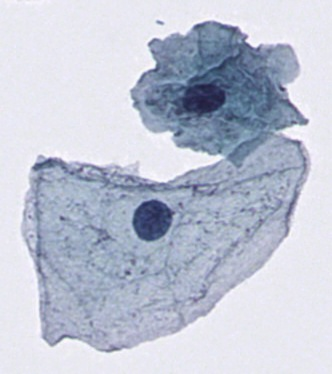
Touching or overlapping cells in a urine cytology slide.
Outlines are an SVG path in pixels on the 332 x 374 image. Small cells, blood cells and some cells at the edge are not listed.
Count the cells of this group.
2 superficial squamous cells.
- d="M152 41L148 47L156 58V65L140 77L130 93V99L139 111L145 127L154 133H169L176 145L240 161L276 131L303 127L306 124L305 117L292 105L286 91V85L298 77L300 71L296 53L288 44L270 43L252 47L240 30L232 25H220L213 21L199 24L188 35L175 33Z": superficial squamous epithelial cell
- d="M303 143L294 137L269 131L254 133L239 140L226 153V159L190 170L166 183L144 179L132 167H100L90 163H73L56 157H40L28 175L30 185L24 197L22 236L36 269L40 292V333L48 345H58L66 339H78L105 353L124 351L140 343L177 333L209 312L234 286L254 275L289 234L300 191L308 179L312 165L310 154Z": superficial squamous epithelial cell